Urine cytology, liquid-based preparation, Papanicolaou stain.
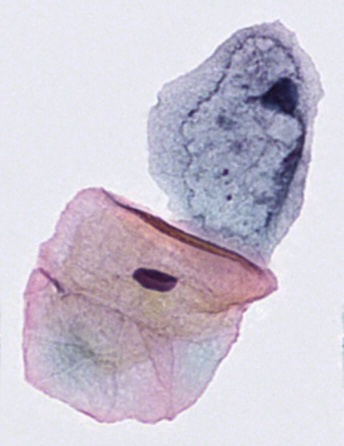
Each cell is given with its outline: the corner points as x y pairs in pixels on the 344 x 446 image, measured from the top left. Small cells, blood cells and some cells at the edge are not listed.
Superficial squamous cell at [278 21 238 30 215 50 210 59 184 77 178 77 161 88 158 102 148 116 146 132 148 169 156 185 170 200 170 213 179 226 213 250 254 267 267 266 277 243 300 215 312 154 312 127 318 102 322 97 322 86 316 67 299 46 293 32]
Superficial squamous cell at [83 189 75 194 58 219 54 235 38 248 38 265 33 269 24 290 24 378 46 395 103 423 115 423 124 419 159 423 174 419 200 399 216 369 240 335 245 310 249 304 274 293 278 287 278 278 268 267 234 251 213 245 196 233 173 225 161 216 102 187]
Cells identified: 2 superficial squamous cells.